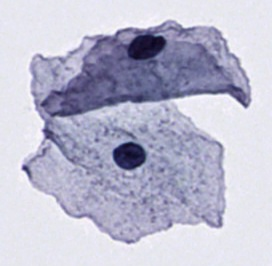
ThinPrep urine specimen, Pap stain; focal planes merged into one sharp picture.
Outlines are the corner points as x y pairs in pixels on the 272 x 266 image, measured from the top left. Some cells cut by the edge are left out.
Superficial squamous epithelial cell at [252 94 250 81 241 62 228 49 222 33 208 25 182 27 174 21 165 21 156 27 122 29 112 37 92 35 82 39 79 48 63 58 46 59 39 55 32 66 32 93 36 109 46 119 60 115 76 115 96 107 125 101 146 103 196 95 228 95 240 104 248 105]
Superficial squamous epithelial cell at [23 161 23 171 38 191 54 196 70 216 92 219 99 230 118 241 134 243 150 233 160 233 178 223 209 225 214 229 220 229 224 224 226 195 222 168 223 144 199 130 172 102 166 99 134 99 104 71 93 69 78 77 64 93 57 107 47 114 42 143]
Cells identified: 2 superficial squamous cells.